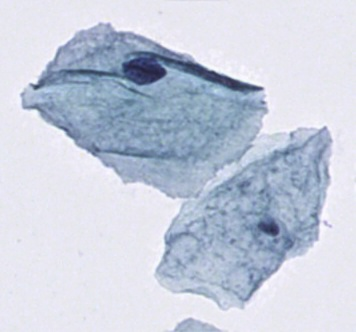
Papanicolaou-stained urine cytology from a healthy person.
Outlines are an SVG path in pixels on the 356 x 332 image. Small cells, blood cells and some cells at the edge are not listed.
Superficial squamous epithelial cell at d="M22 92L20 101L24 107L37 110L48 123L64 131L80 147L108 164L124 182H142L174 198L196 196L216 172L232 162H238L250 150L268 113L266 94L260 86L223 76L200 65L188 54L172 52L133 32L116 31L110 24H99L77 33L46 66L40 80Z"
Superficial squamous epithelial cell at d="M327 127L321 130L299 128L289 135L263 133L255 139L251 150L245 153L243 159L222 162L208 180L203 193L184 204L177 221L167 231V250L158 269V279L162 288L172 295L207 297L225 313L238 314L245 311L279 271L306 256L320 239L323 207L332 189L330 166L333 138Z"
2 superficial squamous cells.